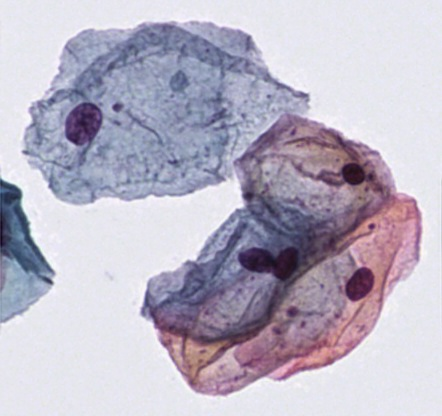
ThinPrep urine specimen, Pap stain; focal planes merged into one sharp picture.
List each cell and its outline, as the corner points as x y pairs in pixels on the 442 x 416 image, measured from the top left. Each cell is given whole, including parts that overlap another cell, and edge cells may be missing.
- [309 97 282 84 269 74 263 56 250 35 237 29 217 26 211 22 145 22 133 30 84 30 66 44 61 54 59 72 51 83 49 92 30 107 31 122 23 136 23 151 30 164 45 176 53 194 67 204 89 204 107 196 121 200 135 200 146 196 181 196 249 172 295 132 300 120 309 112]: superficial squamous cell
- [285 116 254 141 236 162 235 172 248 208 282 244 297 246 308 261 317 262 347 246 366 223 392 203 397 196 397 189 391 170 373 148 350 140 337 130 304 116]: superficial squamous cell
- [295 209 275 202 247 204 230 215 209 236 195 262 185 262 179 270 157 274 149 280 141 314 155 324 161 344 188 385 198 393 226 396 270 373 275 365 275 355 270 350 258 347 256 342 278 318 295 284 319 260 341 247 326 245 316 224]: superficial squamous cell
- [416 197 404 194 357 204 319 219 304 231 282 242 264 267 251 297 246 329 234 354 239 363 262 374 272 383 278 383 299 373 331 367 364 345 381 315 387 297 409 276 422 232]: superficial squamous cell
4 superficial squamous cells.